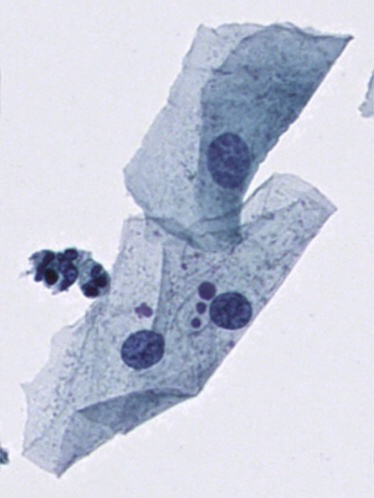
ThinPrep urine specimen, Pap stain; focal planes merged into one sharp picture.
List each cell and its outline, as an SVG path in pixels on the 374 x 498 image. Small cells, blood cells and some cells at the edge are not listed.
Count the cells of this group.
In this view: 2 superficial squamous cells.
Superficial squamous epithelial cell at d="M351 36L325 35L289 23H277L268 27L253 23H228L221 27L199 26L191 49L183 61L181 75L169 92L165 109L157 115L140 149L123 172L125 186L138 206L171 235H177L197 249L213 253L229 251L239 241L241 203L253 175L277 139L298 118L350 42Z"
Superficial squamous epithelial cell at d="M332 203L298 177L283 173L271 178L252 195L250 202L255 214L247 224L237 221L203 223L195 229H186L169 219L149 215H132L127 218L121 232L119 252L111 267V284L108 290L80 320L55 333L51 339V355L46 366L25 386V457L49 473L63 475L69 465L85 458L115 436L127 433L173 405L199 395L232 346L251 327L255 315L288 276L321 225L333 213Z"